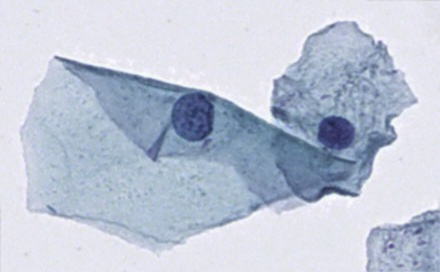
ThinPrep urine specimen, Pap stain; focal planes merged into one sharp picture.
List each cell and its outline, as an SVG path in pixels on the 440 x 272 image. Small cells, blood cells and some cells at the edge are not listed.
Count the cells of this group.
2 superficial squamous cells.
- d="M350 20L335 22L310 35L299 59L287 67L285 73L272 84L270 113L277 130L270 146L271 153L291 190L304 202H316L328 194L359 195L372 172L375 154L382 146L394 143L398 138L391 125L392 119L416 100L406 84L405 76L394 66L384 44Z": superficial squamous cell
- d="M20 133L28 179L26 206L31 212L76 220L154 252H166L194 234L240 220L260 207L272 206L278 212H286L304 202H316L338 190L334 160L226 98L204 90L169 84L156 78H144L70 61L62 56H56L50 61L45 78L34 92Z": superficial squamous cell